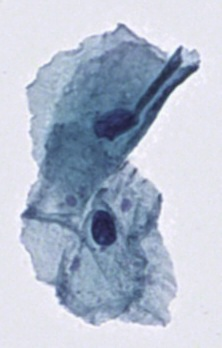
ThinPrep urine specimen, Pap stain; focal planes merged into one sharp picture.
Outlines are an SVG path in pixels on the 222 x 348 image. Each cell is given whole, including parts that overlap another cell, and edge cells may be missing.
1. Superficial squamous cell: d="M195 51L181 48L175 54H168L134 35L127 26H119L105 34L90 36L75 50H65L46 63L27 88L33 154L39 162L42 178L66 199L74 202L85 200L101 182L122 166L155 120L167 96L197 70L199 56Z"
2. Superficial squamous cell: d="M57 127L39 160V178L27 194V206L21 214V241L33 258V270L37 280L53 284L64 308L89 324L98 326L109 320H123L149 326H167L171 320L169 304L177 290V282L171 259L157 228L161 213L159 191L134 165L127 163L114 147L85 128L69 124Z"
2 superficial squamous cells.